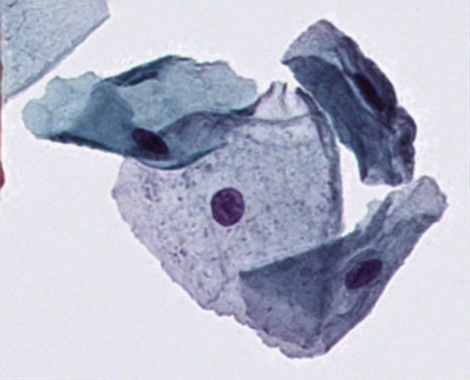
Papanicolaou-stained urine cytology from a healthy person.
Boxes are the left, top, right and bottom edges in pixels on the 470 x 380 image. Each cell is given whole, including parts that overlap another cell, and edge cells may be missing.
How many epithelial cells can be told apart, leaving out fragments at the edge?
4 superficial squamous cells.
Superficial squamous cells: left=281, top=20, right=417, bottom=186; left=23, top=54, right=259, bottom=170; left=111, top=82, right=353, bottom=328; left=239, top=176, right=447, bottom=358